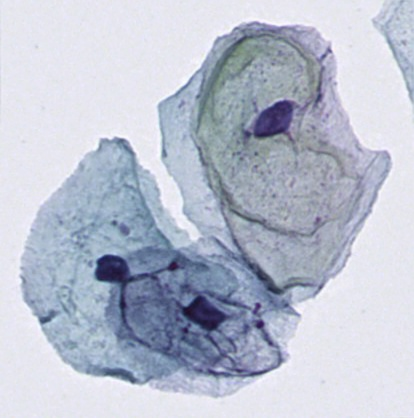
Touching or overlapping cells in a urine cytology slide.
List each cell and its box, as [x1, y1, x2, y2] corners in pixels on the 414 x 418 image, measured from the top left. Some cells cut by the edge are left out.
Superficial squamous cell at [157, 21, 391, 301]
Superficial squamous cell at [21, 137, 198, 385]
Superficial squamous cell at [109, 238, 301, 397]
In this view: 3 superficial squamous cells.